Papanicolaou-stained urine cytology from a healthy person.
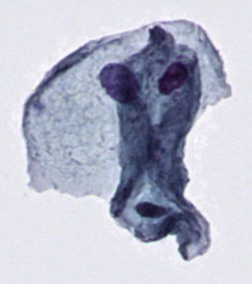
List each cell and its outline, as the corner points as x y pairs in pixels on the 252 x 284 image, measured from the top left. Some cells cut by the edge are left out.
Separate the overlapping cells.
2 superficial squamous cells.
1. Superficial squamous cell: [204 31 190 20 153 23 139 30 94 40 55 65 29 95 22 118 28 150 28 176 32 190 38 193 57 190 76 198 93 197 108 201 124 201 138 194 139 188 145 185 145 170 161 163 177 150 179 141 202 110 214 107 219 100 232 96 222 60]
2. Superficial squamous cell: [156 27 149 32 147 47 119 65 122 176 110 199 109 213 120 227 129 228 136 240 161 241 169 235 176 237 180 257 184 262 205 256 210 250 209 223 192 203 183 199 183 193 190 184 185 166 186 142 202 100 200 65 190 48 177 43 166 29]